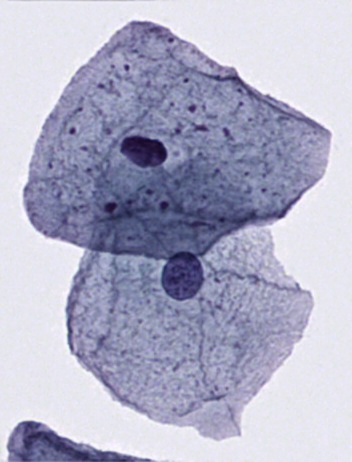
Touching or overlapping cells in a urine cytology slide.
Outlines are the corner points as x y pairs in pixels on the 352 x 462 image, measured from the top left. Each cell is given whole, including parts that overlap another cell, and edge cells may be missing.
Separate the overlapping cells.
2 superficial squamous cells.
1. Superficial squamous cell: [22 197 26 215 31 223 50 239 111 253 138 253 153 257 171 257 176 253 200 255 218 238 254 225 268 227 284 217 326 171 332 135 326 127 312 121 305 114 278 99 257 92 244 83 234 69 214 63 196 47 178 39 166 27 148 21 134 21 116 31 110 41 78 69 64 89 34 145 34 155 30 161 28 181]
2. Superficial squamous cell: [200 159 192 161 166 179 141 205 99 226 93 241 83 253 72 280 66 303 66 321 71 353 86 370 98 377 118 403 157 423 194 427 208 439 223 441 237 437 241 433 245 405 291 353 306 329 314 301 307 290 302 289 283 271 274 253 274 241 270 231 262 225 250 222 245 211 229 199 221 169]